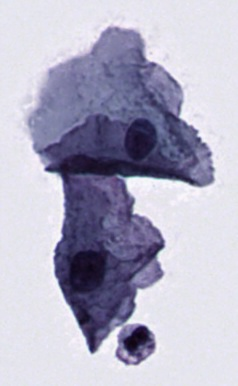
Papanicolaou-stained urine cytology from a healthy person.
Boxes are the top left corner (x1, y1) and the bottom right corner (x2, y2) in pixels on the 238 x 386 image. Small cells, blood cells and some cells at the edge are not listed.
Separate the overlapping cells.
In this view: 2 superficial squamous cells and 1 urothelial cell.
Urothelial cell: x1=115, y1=323, x2=157, y2=365
Superficial squamous cells: x1=25, y1=27, x2=215, y2=187; x1=53, y1=151, x2=165, y2=353